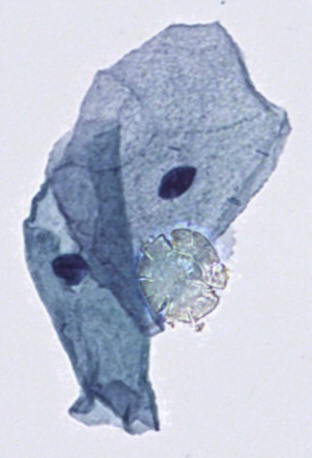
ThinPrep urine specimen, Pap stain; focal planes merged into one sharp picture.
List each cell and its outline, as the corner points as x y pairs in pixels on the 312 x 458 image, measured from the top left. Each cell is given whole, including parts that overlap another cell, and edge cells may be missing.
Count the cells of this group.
Cells identified: 2 superficial squamous cells.
- [218 23 171 25 120 59 114 67 98 71 83 99 79 121 69 134 57 142 50 153 46 181 64 216 68 233 84 251 92 275 112 289 118 299 129 307 136 296 138 280 144 275 139 250 151 248 165 239 179 243 191 235 202 239 208 246 207 252 201 255 204 261 218 259 213 241 220 242 228 235 231 223 242 213 251 196 266 183 276 167 292 129 285 111 263 98 248 77 243 53 225 28]: superficial squamous cell
- [94 129 71 135 67 154 48 167 46 181 35 195 22 225 24 256 34 286 50 313 62 347 72 361 82 387 82 393 71 407 70 415 85 425 116 425 129 433 145 433 156 430 160 425 148 376 150 337 159 332 159 327 148 311 148 298 140 279 140 261 126 217 118 155 118 133 115 129]: superficial squamous cell